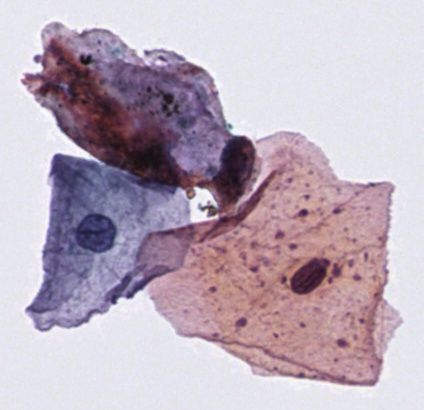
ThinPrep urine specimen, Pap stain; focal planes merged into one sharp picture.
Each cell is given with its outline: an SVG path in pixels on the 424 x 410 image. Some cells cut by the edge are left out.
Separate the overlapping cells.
Cells identified: 3 superficial squamous cells and 1 urothelial cell.
Superficial squamous epithelial cell at d="M42 29L40 34L44 74L26 76L24 85L38 104L53 114L61 131L72 142L104 164L122 170L147 187L162 191H190L196 187L210 189L219 179L240 180L252 160L248 141L237 144L235 138L230 136L216 85L202 68L171 51L154 49L142 55L132 51L115 34L99 27L75 32L62 23L53 21Z"
Urothelial cell at d="M242 135L229 140L222 151L217 171L206 182L208 191L225 209L240 201L244 195L256 162L253 140Z"
Superficial squamous epithelial cell at d="M173 178L164 175L137 177L124 168L80 159L74 155L52 157L48 182L52 189L50 221L42 255L44 280L40 291L26 310L39 330L48 331L57 325L68 329L83 325L94 315L106 312L116 301L136 295L149 282L170 273L180 265L192 242V226L189 225L187 197Z"
Superficial squamous epithelial cell at d="M263 137L255 143L252 161L245 173L226 167L221 173L220 180L234 187L236 197L225 205L219 216L208 221L155 231L143 240L138 252V270L146 279V291L156 311L180 337L204 339L215 343L248 364L260 377H292L350 387H372L380 379L384 353L389 341L402 323L401 316L382 297L390 275L388 234L394 186L390 181L350 183L340 180L330 169L321 150L297 133L282 131Z"